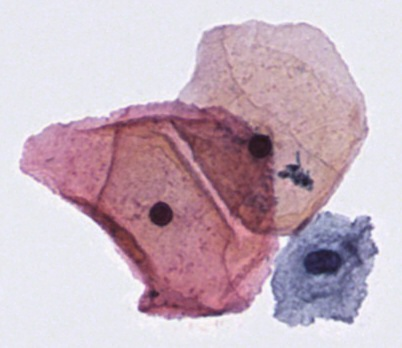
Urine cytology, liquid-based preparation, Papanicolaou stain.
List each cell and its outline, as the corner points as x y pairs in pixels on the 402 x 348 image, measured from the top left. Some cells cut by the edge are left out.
1. Superficial squamous epithelial cell: [210 28 199 41 193 76 173 104 175 129 190 148 197 168 209 186 240 223 259 234 289 236 312 221 325 208 360 152 369 132 365 99 333 42 311 24 267 24 251 20 243 24 225 24]
2. Superficial squamous epithelial cell: [28 138 19 162 21 172 37 180 101 226 113 240 117 252 133 276 146 286 145 294 139 298 138 304 142 313 167 320 186 320 240 314 250 308 271 276 271 265 279 250 279 236 275 228 275 172 262 140 247 124 223 108 200 108 182 100 170 100 123 108 109 116 91 116 74 122 53 124]
3. Superficial squamous epithelial cell: [372 219 361 216 350 220 334 212 320 212 290 236 285 250 279 255 271 280 271 290 277 302 275 318 294 328 307 328 319 319 345 324 354 322 367 296 367 279 379 252 373 239]
In this view: 3 superficial squamous cells.